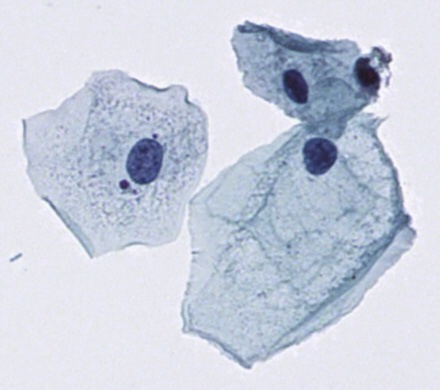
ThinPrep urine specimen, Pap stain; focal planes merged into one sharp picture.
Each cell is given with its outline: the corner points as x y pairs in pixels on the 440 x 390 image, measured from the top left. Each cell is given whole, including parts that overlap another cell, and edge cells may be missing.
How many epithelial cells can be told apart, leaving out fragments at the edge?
3 superficial squamous cells.
1. Superficial squamous epithelial cell: [232 33 232 49 236 53 246 89 276 104 288 117 298 119 312 130 332 139 338 137 347 120 376 98 380 90 380 73 361 55 360 47 349 39 318 41 258 23 242 23]
2. Superficial squamous epithelial cell: [184 86 156 87 137 81 116 69 96 71 76 95 52 111 27 118 23 124 22 147 28 160 26 170 36 192 75 234 90 256 100 257 132 245 166 245 182 233 186 205 201 183 208 154 208 117 192 103]
3. Superficial squamous epithelial cell: [380 116 375 113 358 113 349 117 329 115 292 127 273 142 248 152 234 165 220 171 188 203 188 235 192 256 182 299 182 331 185 334 206 340 240 367 250 369 342 319 409 250 416 239 416 232 404 207 398 171 378 137 382 121]